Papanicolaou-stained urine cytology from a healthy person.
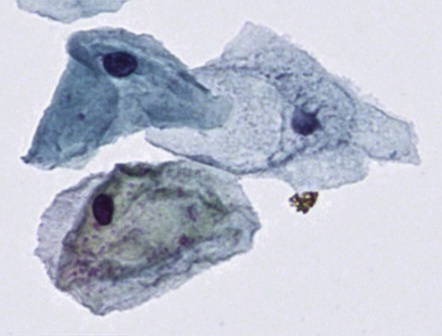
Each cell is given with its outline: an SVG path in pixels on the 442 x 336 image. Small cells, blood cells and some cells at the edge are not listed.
Superficial squamous epithelial cell at d="M233 100L225 94L210 92L188 72L180 57L168 52L156 36H141L115 27L76 32L66 42L68 59L63 75L32 135L28 155L21 159L27 165L42 171H80L98 155L102 145L116 144L128 135L148 128H217L224 124Z"
Superficial squamous epithelial cell at d="M149 111L151 128L147 138L154 146L177 156L219 166L235 177L281 178L299 190H328L361 181L368 174L369 163L372 160L417 165L421 161L417 150V133L410 122L389 116L373 98L361 95L352 82L329 73L306 51L254 22H248L242 27L217 60L188 72L167 95L153 101Z"
Superficial squamous epithelial cell at d="M259 215L244 194L240 181L213 162L192 158H178L159 164L127 162L117 165L104 176H87L77 186L58 194L43 212L39 222L35 254L47 266V273L58 290L93 313L103 315L115 310L135 308L180 287L189 278L235 255L249 252L261 227Z"
3 superficial squamous cells.